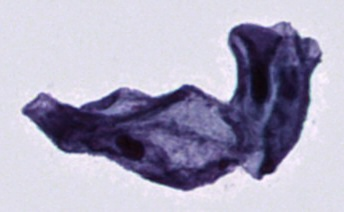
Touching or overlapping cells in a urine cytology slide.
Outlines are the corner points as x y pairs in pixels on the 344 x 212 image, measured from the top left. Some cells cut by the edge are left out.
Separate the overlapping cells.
In this view: 3 superficial squamous cells.
Superficial squamous epithelial cell at [288 22 279 22 269 28 258 24 240 24 234 26 228 34 228 46 238 64 238 89 228 105 228 117 246 152 244 168 255 180 262 180 274 173 300 138 310 107 310 76 322 59 320 44 313 38 302 38]
Superficial squamous epithelial cell at [288 22 278 22 270 28 258 24 238 24 228 34 228 45 238 64 238 90 226 107 226 114 242 146 242 164 255 180 263 180 274 173 299 140 310 108 310 76 322 57 319 43 313 38 302 38]
Superficial squamous epithelial cell at [260 142 260 130 250 116 238 107 225 104 195 86 183 86 157 97 122 88 82 109 74 109 47 94 41 94 22 109 64 152 112 160 150 182 177 190 195 190 246 166]